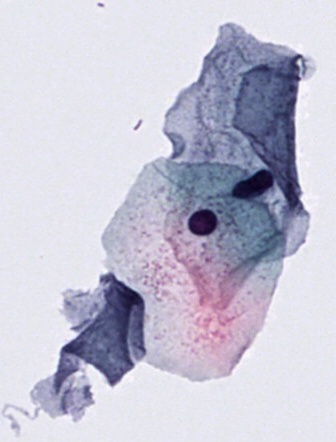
Papanicolaou-stained urine cytology from a healthy person.
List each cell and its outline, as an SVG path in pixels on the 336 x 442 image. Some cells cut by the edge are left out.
Superficial squamous epithelial cell at d="M234 23H226L219 29L215 47L205 57L199 79L176 97L162 123V129L172 147L168 167L174 209L168 223L169 244L186 265L200 292L211 299H219L240 285L258 263L268 259H282L297 252L305 241L310 225V214L302 207L296 173L294 113L300 81L299 57L290 47L257 41Z"
Superficial squamous epithelial cell at d="M157 159L142 169L135 185L102 233L106 269L114 280L112 293L132 319L130 344L139 358L160 370L191 381H209L226 377L234 371L266 319L268 305L282 269V259L285 258L284 234L270 204L268 189L262 180L250 177L234 166L217 161L188 163Z"
In this view: 2 superficial squamous cells.